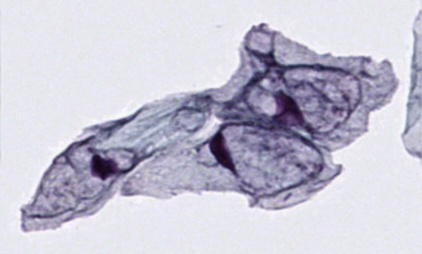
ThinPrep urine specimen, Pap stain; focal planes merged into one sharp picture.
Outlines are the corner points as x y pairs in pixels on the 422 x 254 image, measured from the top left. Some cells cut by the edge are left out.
1. Superficial squamous cell: [207 91 211 113 222 123 235 123 265 133 291 133 326 153 334 153 354 142 369 129 369 113 390 102 399 82 392 65 383 59 377 61 361 55 319 55 304 45 291 41 269 25 259 23 248 30 239 47 239 68 234 76 221 89]
2. Superficial squamous cell: [233 93 228 88 172 96 99 124 91 133 99 152 106 160 138 165 148 156 184 148 205 139 228 116 234 101]
3. Superficial squamous cell: [345 167 329 154 324 144 301 122 275 113 253 112 216 119 169 139 149 152 132 168 126 178 123 193 158 201 167 201 187 192 233 194 255 201 265 212 276 212 303 204 320 195 339 178]
4. Superficial squamous cell: [143 144 127 132 103 129 67 145 47 169 24 204 23 230 43 232 64 223 88 221 86 218 104 207 146 163 148 155]
In this view: 4 superficial squamous cells.